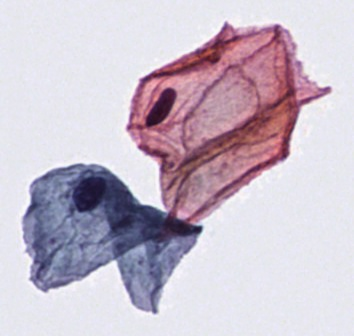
Papanicolaou-stained urine cytology from a healthy person.
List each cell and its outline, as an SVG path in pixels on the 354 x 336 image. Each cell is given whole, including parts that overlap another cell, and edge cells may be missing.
- d="M277 24L235 28L226 23L215 37L189 54L151 71L138 82L129 105L127 134L137 148L159 162L163 208L181 220L201 222L227 198L283 162L291 151V135L299 108L331 92L326 86H319L307 77L302 64L297 60L295 40L288 31Z": superficial squamous epithelial cell
- d="M168 221L161 214L138 203L118 178L104 166H67L45 173L31 184L30 206L22 218L26 253L31 259L30 280L43 294L83 281L119 254L138 247L169 226Z": superficial squamous epithelial cell
- d="M92 170L90 180L104 203L109 244L124 291L138 311L155 315L172 272L196 243L202 229L173 214L141 205L133 191L127 190L116 174L107 170Z": superficial squamous epithelial cell
Cells identified: 3 superficial squamous cells.